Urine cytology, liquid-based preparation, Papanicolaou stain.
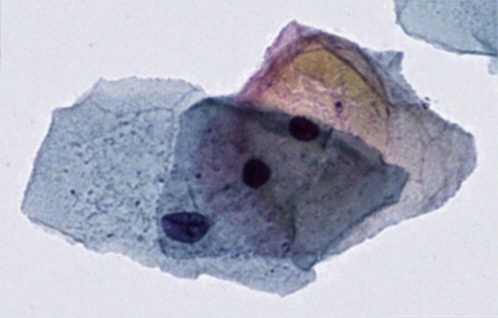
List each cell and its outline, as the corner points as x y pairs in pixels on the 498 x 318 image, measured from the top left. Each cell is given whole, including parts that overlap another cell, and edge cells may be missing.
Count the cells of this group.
2 superficial squamous cells.
1. Superficial squamous cell: [293 21 287 24 269 45 261 66 243 85 241 93 231 98 244 127 242 135 236 141 228 143 216 131 201 127 194 116 187 114 184 117 175 155 175 182 183 189 184 198 180 201 171 201 171 205 187 209 198 216 211 234 225 245 263 257 285 257 296 264 311 267 323 259 345 252 386 227 429 213 441 206 475 169 477 150 474 139 465 129 437 115 410 87 402 73 401 51 369 51 348 39]
2. Superficial squamous cell: [53 112 49 132 35 157 31 179 21 203 24 215 37 225 96 253 123 253 147 267 161 269 181 279 197 279 204 273 211 273 227 281 237 281 278 295 290 295 314 282 315 271 311 267 313 262 297 244 295 204 300 192 309 185 323 163 327 139 325 128 314 125 307 134 298 135 293 131 290 119 284 113 255 106 242 97 206 97 203 90 181 79 101 79 72 106 59 107]